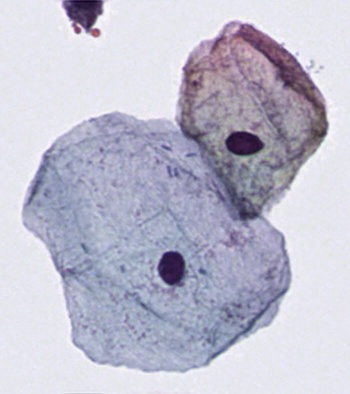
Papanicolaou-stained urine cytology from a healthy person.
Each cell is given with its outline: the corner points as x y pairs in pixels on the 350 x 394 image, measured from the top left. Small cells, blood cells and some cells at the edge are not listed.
Superficial squamous epithelial cell at [231 21 217 37 195 45 187 57 181 76 175 122 184 136 198 149 232 215 241 221 249 221 274 208 287 195 296 174 327 134 329 123 322 93 313 85 294 56 255 26]
Superficial squamous epithelial cell at [79 123 61 135 44 152 39 169 28 185 21 215 24 226 47 245 53 265 61 275 65 303 71 319 71 337 75 347 91 361 102 365 141 371 182 373 209 365 216 356 237 342 268 326 276 317 291 283 291 267 284 236 237 191 228 176 213 165 202 142 169 119 137 119 125 113 108 113]
2 superficial squamous cells.